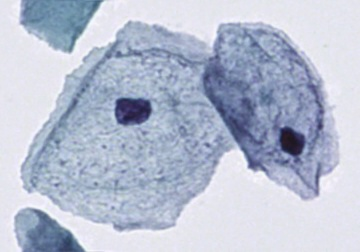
Urine cytology, liquid-based preparation, Papanicolaou stain.
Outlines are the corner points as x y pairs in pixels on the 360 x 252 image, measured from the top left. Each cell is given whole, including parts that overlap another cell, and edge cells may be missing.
- [221 24 216 34 214 50 202 76 205 94 224 120 236 144 242 148 252 169 264 172 276 184 290 189 308 202 316 199 320 192 321 178 336 168 340 158 338 132 323 79 298 46 278 28 263 22]: superficial squamous epithelial cell
- [137 20 123 25 110 45 88 52 81 64 67 76 52 116 32 140 22 165 22 182 28 191 44 194 66 212 93 222 110 224 120 232 165 230 172 227 185 205 208 186 219 159 237 144 238 134 250 119 252 111 243 84 209 49 207 43 191 34 174 32 158 24]: superficial squamous epithelial cell
2 superficial squamous cells.